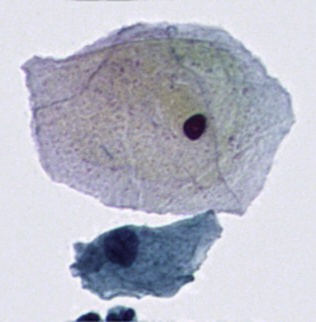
Urine cytology, liquid-based preparation, Papanicolaou stain.
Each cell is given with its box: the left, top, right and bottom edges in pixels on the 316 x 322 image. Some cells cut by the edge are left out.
1. Superficial squamous cell: left=22, top=21, right=296, bottom=215
2. Superficial squamous cell: left=68, top=213, right=222, bottom=299
2 superficial squamous cells.